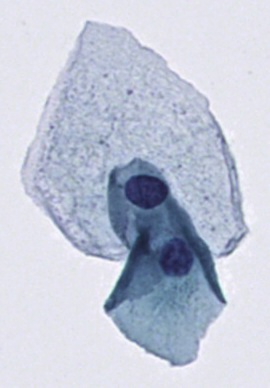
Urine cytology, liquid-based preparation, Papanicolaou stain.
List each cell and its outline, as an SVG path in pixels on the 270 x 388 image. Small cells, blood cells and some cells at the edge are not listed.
Superficial squamous epithelial cell at d="M90 22L79 34L77 44L45 102L37 134L28 148L21 168L24 189L69 242L89 256L113 262H126L131 258L168 260L182 252H203L215 258L233 254L247 234V225L241 210L237 167L223 132L209 110L206 97L171 72L157 52L140 45L129 30L101 22Z"
Superficial squamous epithelial cell at d="M136 155L125 163L113 165L109 174L108 214L112 229L126 246L127 258L119 279L104 304V310L123 337L134 341L170 366L184 368L196 359L200 340L205 336L210 322L226 307L213 257L203 237L196 232L189 211L175 200L163 170L148 159Z"
In this view: 2 superficial squamous cells.